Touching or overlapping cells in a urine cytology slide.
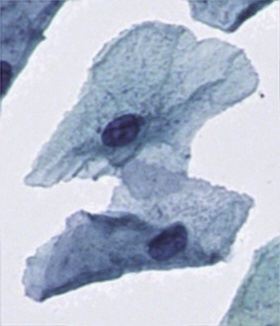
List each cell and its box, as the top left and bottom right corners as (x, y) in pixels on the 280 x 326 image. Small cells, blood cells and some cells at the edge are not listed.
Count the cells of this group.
In this view: 2 superficial squamous cells.
Superficial squamous cells: (24, 21), (259, 199); (22, 157), (254, 301)